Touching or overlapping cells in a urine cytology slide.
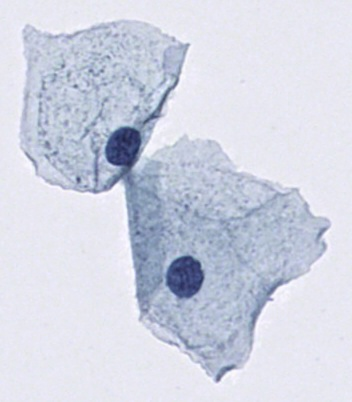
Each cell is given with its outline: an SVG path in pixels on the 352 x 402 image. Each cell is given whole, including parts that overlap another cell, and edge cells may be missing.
- d="M153 25L138 21H111L66 35L48 34L30 25L25 28L22 39L26 54V85L20 119V145L24 155L31 160L37 174L44 181L82 193H105L120 184L139 161L155 124L162 119L166 102L180 77L187 44L174 40Z": superficial squamous cell
- d="M186 137L174 145L153 152L131 168L124 179L128 232L136 273L138 316L141 323L154 336L183 350L203 368L210 379L220 381L228 372L244 366L249 359L255 323L273 292L280 285L303 275L325 253L324 233L330 229V219L314 215L294 188L282 187L235 170L216 142Z": superficial squamous cell
2 superficial squamous cells.